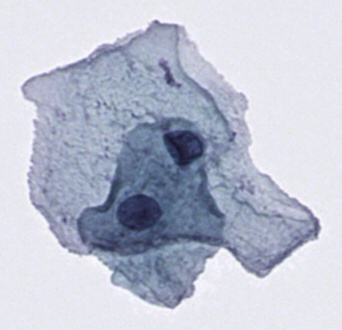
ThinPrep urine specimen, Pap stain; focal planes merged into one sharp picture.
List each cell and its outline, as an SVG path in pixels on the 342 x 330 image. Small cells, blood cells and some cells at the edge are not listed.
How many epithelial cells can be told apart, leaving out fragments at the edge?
In this view: 2 superficial squamous cells.
1. Superficial squamous cell: d="M26 80L21 88L23 97L33 101L37 107L29 169L30 201L44 215L63 247L71 253H93L114 267L125 259L179 243L204 245L212 251L224 247L233 253L249 272L257 277H265L299 245L319 235V223L309 209L287 196L252 165L249 156L251 135L245 123L246 97L235 91L203 59L181 25L154 21L147 29L102 45L87 59Z"
2. Superficial squamous cell: d="M185 116L142 121L117 153L116 182L107 202L95 209L83 211L79 221L82 239L106 262L110 283L127 295L165 312L180 307L191 298L205 264L223 244L226 232L225 217L213 197L210 161L205 140L197 125Z"